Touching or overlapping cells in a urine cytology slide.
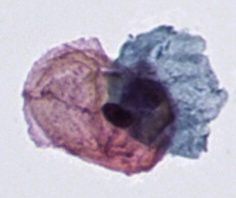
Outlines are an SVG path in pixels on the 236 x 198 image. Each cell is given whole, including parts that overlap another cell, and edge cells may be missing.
1. Superficial squamous epithelial cell: d="M161 25L131 38L120 49L116 61L108 67L106 85L110 96V117L128 133L163 153L170 152L196 159L206 153L210 138V122L228 101V94L220 87L206 57V40L194 33H183L168 25Z"
2. Superficial squamous epithelial cell: d="M41 56L28 74L22 93L28 135L36 146L42 149H60L78 159L125 175L143 174L155 166L171 149L180 119L170 93L153 74L112 62L96 37H85L58 45Z"
Cells identified: 2 superficial squamous cells.